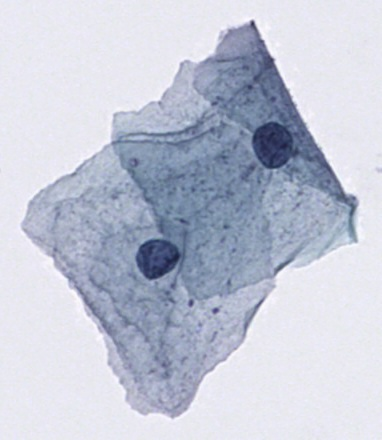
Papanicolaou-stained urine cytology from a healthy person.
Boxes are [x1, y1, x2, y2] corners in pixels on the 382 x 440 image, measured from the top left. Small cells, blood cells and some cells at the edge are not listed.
1. Superficial squamous cell: [113, 22, 359, 298]
2. Superficial squamous cell: [21, 122, 275, 418]
Cells identified: 2 superficial squamous cells.